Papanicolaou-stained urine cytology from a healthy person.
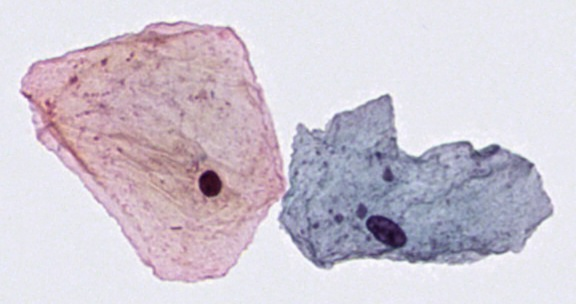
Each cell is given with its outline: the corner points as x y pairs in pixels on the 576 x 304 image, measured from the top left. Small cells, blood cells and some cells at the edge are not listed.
Superficial squamous epithelial cell at [32 64 21 80 20 92 30 105 36 140 43 147 52 150 60 162 82 180 106 212 115 218 139 258 153 274 169 282 203 282 227 275 240 254 252 242 256 229 272 205 280 200 288 188 274 120 252 68 250 53 236 32 228 26 207 26 193 22 156 22 146 26 140 33 123 34 104 40 96 46 73 50 58 58 46 58]
Superficial squamous epithelial cell at [296 129 288 162 290 190 282 201 278 224 299 251 318 268 328 270 340 262 366 258 410 264 470 264 492 254 520 251 532 232 554 211 534 164 501 146 487 146 476 150 470 142 461 140 440 144 426 150 419 157 402 151 396 138 394 102 388 94 358 108 338 113 324 130 302 124]
2 superficial squamous cells.